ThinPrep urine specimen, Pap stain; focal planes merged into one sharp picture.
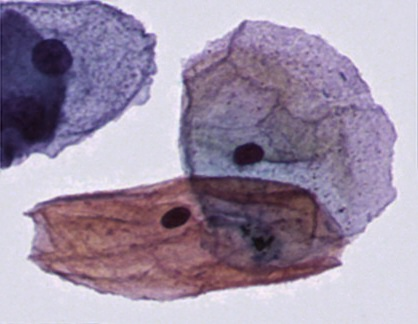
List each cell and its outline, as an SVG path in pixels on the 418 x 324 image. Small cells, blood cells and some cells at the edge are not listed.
1. Superficial squamous epithelial cell: d="M247 20L227 35L209 42L183 65L181 120L177 140L179 164L187 176L193 196L209 221H237L252 228L267 230L289 242L340 248L347 240L359 236L367 224L378 217L397 196L391 177L396 130L384 110L371 98L366 82L349 58L339 54L323 39L301 29L262 20Z"
2. Superficial squamous epithelial cell: d="M27 213L35 224V237L29 254L31 262L44 272L77 286L91 288L100 294H116L133 300L170 302L209 292L275 286L312 278L340 266L341 252L345 244L344 236L330 213L309 191L285 182H268L242 176H182L124 190L67 194L39 203Z"
In this view: 2 superficial squamous cells.